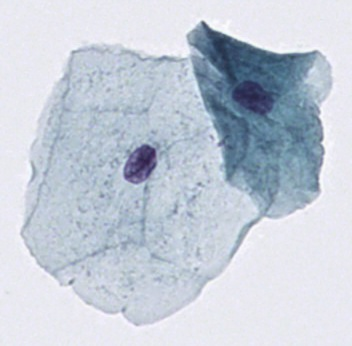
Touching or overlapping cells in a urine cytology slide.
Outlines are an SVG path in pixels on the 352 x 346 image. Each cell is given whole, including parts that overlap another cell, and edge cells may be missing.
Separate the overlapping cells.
2 superficial squamous cells.
- d="M198 24L187 35L186 43L192 51L190 61L194 77L216 129L226 181L248 195L263 216L272 219H281L313 203L322 191L320 170L324 161V131L320 107L332 86L329 63L316 51L271 53L228 37L206 23Z": superficial squamous epithelial cell
- d="M92 45L70 54L65 71L38 116L29 150L31 178L25 194L26 208L21 234L35 260L51 273L58 286L69 285L90 307L120 313L133 326H146L163 321L194 302L204 288L233 263L247 235L268 215L277 194L284 144L281 126L270 114V106L277 97L280 83L275 76L246 62L209 59L194 54L162 57L144 54L124 45Z": superficial squamous epithelial cell